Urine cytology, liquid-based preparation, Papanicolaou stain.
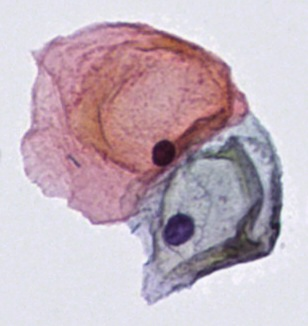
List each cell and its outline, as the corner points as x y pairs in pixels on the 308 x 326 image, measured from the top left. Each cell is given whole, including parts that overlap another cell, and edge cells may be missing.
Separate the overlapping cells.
In this view: 2 superficial squamous cells.
1. Superficial squamous cell: [144 23 92 23 70 35 55 37 37 49 33 55 38 73 30 93 30 125 20 143 24 172 44 195 64 200 74 211 82 213 95 225 121 223 154 206 162 199 170 177 176 169 193 159 219 134 238 125 250 113 246 95 237 88 230 68 220 57 191 41]
2. Superficial squamous cell: [243 95 238 95 222 110 210 113 192 125 174 145 175 167 144 176 137 181 130 193 128 227 142 247 144 267 140 293 149 303 156 303 171 293 194 285 198 279 226 267 256 261 270 255 280 236 282 161 270 133 249 113]